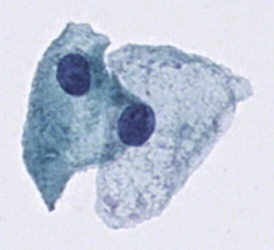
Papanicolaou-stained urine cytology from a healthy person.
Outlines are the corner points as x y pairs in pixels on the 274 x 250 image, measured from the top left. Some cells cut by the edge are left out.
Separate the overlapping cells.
2 superficial squamous cells.
1. Superficial squamous cell: [80 22 66 25 60 37 40 58 33 78 21 143 26 172 42 202 51 212 56 209 58 197 74 174 106 168 126 150 147 140 145 104 121 85 107 69 105 52 111 45 110 39 94 33 87 24]
2. Superficial squamous cell: [247 79 205 56 183 54 168 46 130 43 109 53 107 60 111 66 112 79 102 109 105 128 104 153 98 173 95 214 109 227 124 229 149 221 166 208 226 133 234 118 236 105 252 95 253 88]